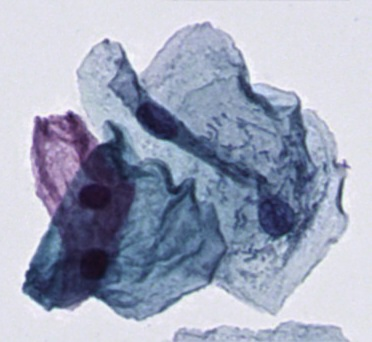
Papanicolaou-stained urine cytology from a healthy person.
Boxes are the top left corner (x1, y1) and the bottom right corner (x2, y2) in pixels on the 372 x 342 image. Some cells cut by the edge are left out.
Superficial squamous cells: x1=77, y1=22, x2=349, y2=313; x1=30, y1=112, x2=134, y2=313; x1=24, y1=120, x2=229, y2=323
In this view: 3 superficial squamous cells.